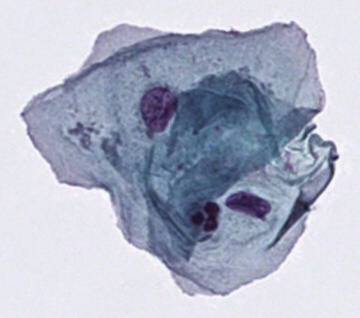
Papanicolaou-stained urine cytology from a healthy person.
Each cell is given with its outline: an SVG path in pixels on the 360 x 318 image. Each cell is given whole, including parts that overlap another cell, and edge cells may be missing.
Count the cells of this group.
2 superficial squamous cells.
Superficial squamous cell at d="M324 88L318 72L313 40L295 22L248 30L201 31L181 35H162L144 28H109L96 36L82 64L74 73L46 86L27 103L20 116L32 143L55 176L67 185L105 189L112 196L118 236L130 244L153 252L162 263L178 270L179 267L189 266L196 259L205 225L225 197L244 178L283 151L325 109Z"
Superficial squamous cell at d="M237 71H227L204 78L182 90L153 121L139 148V175L150 197V249L170 274L173 284L200 300L221 297L271 275H277L292 256L309 213L319 202L338 166V149L333 143L324 140L299 113Z"